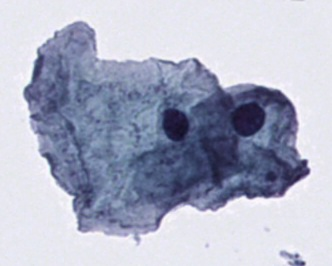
ThinPrep urine specimen, Pap stain; focal planes merged into one sharp picture.
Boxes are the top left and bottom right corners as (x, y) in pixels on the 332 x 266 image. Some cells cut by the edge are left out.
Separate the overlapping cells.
Cells identified: 2 superficial squamous cells.
- (23, 22), (246, 238): superficial squamous epithelial cell
- (131, 84), (311, 214): superficial squamous epithelial cell